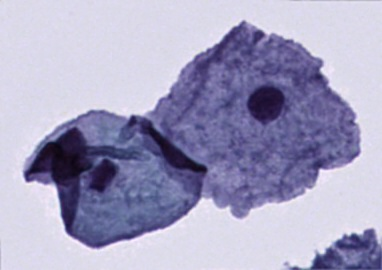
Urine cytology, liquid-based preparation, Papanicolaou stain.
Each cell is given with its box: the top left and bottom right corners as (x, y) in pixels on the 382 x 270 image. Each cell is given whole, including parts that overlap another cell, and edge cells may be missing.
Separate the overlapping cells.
2 superficial squamous cells.
Superficial squamous epithelial cell at (147, 21), (361, 219)
Superficial squamous epithelial cell at (49, 109), (205, 249)